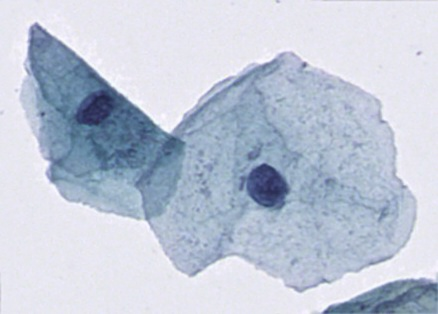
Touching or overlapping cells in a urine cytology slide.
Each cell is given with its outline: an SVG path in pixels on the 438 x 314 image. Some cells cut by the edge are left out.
Superficial squamous epithelial cell at d="M32 25L25 58L26 75L21 88V103L39 143V150L49 163L47 177L69 201L91 205L101 212L131 219L155 218L169 205L177 188L185 151L178 138L158 128L141 109L127 101L94 68L40 24Z"
Superficial squamous epithelial cell at d="M378 100L363 89L307 64L290 51L282 52L267 63L247 66L239 75L213 85L179 121L173 135L167 138L139 181L143 216L149 221L153 233L176 268L185 275H197L219 259L237 255L279 278L293 290L307 291L316 285L336 281L345 273H355L395 257L409 240L414 229L417 203L413 193L404 186L395 172V138L383 119V110Z"
In this view: 2 superficial squamous cells.